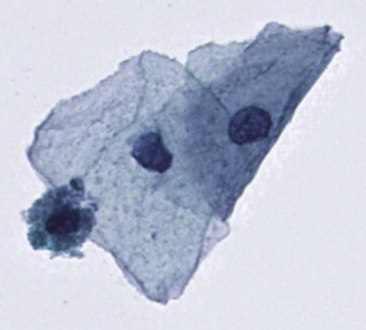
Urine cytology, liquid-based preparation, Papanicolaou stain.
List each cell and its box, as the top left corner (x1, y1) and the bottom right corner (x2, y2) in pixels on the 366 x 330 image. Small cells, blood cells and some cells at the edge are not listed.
1. Superficial squamous epithelial cell: x1=150, y1=23, x2=343, y2=221
2. Superficial squamous epithelial cell: x1=27, y1=51, x2=263, y2=305
3. Superficial squamous epithelial cell: x1=23, y1=181, x2=95, y2=255
3 superficial squamous cells.